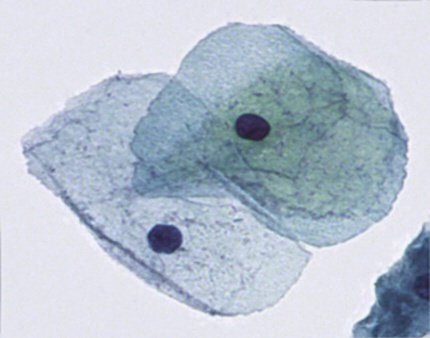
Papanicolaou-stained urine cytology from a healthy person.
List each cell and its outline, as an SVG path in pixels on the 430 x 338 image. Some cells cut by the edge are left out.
1. Superficial squamous epithelial cell: d="M133 131L131 149L137 162L133 185L141 195L211 197L220 193H231L241 199L258 220L271 230L312 247L339 244L357 236L387 216L407 175L409 141L393 108L388 87L365 71L341 59H335L285 25L230 23L208 34L188 52L176 77L159 91Z"
2. Superficial squamous epithelial cell: d="M21 139V149L31 175L65 201L109 257L165 295L195 311L214 317H237L272 307L301 277L311 261V251L305 247L300 217L265 187L260 173L235 135L199 97L173 77L163 73L113 75L71 99L63 111L53 115L39 128L29 131Z"
In this view: 2 superficial squamous cells.